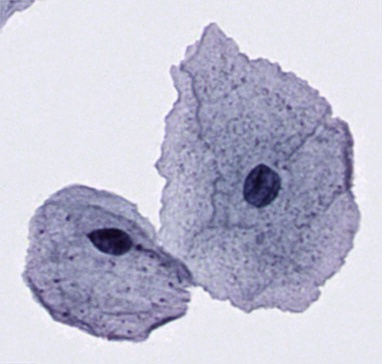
Touching or overlapping cells in a urine cytology slide.
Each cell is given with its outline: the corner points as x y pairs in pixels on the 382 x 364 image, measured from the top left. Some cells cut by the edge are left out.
1. Superficial squamous cell: [210 24 205 28 203 36 187 49 183 62 171 69 179 97 165 118 165 138 155 166 165 178 159 216 160 249 172 276 185 286 197 286 211 297 231 302 235 308 245 312 277 308 283 312 299 314 319 300 324 281 342 266 361 222 359 208 353 197 351 130 345 122 332 114 329 102 306 81 281 70 271 60 247 58 217 24]
2. Superficial squamous cell: [55 192 31 218 23 281 37 302 56 321 107 340 143 342 157 326 177 320 186 314 191 300 190 270 179 258 160 246 155 226 132 201 107 190 89 188 83 184 72 184]
2 superficial squamous cells.